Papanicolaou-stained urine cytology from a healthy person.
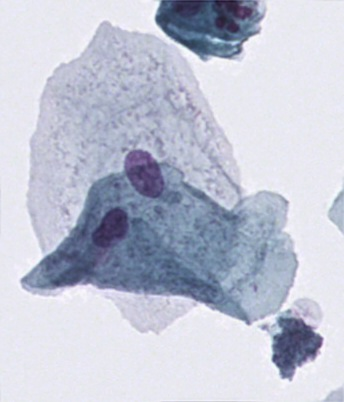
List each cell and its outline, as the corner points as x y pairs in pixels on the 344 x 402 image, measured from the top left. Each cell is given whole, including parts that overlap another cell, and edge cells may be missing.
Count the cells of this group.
2 superficial squamous cells.
Superficial squamous epithelial cell at [104 21 79 54 68 62 60 63 49 76 41 99 36 127 30 139 30 163 26 180 27 208 40 253 41 270 50 285 90 287 105 296 133 328 157 333 173 316 208 299 235 266 235 241 239 221 238 171 231 147 207 108 197 79 181 51 168 42 170 40 139 28 117 27]
Superficial squamous epithelial cell at [269 188 254 191 238 201 235 266 219 282 211 296 202 302 251 324 276 312 284 303 293 285 297 267 296 249 282 229 289 218 286 202]